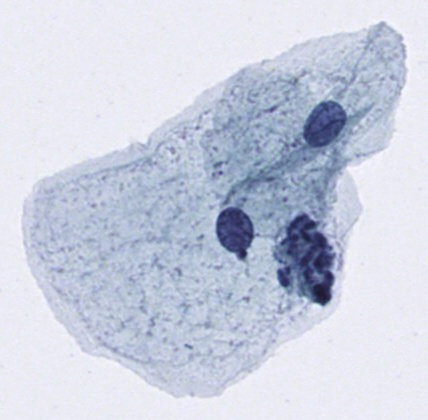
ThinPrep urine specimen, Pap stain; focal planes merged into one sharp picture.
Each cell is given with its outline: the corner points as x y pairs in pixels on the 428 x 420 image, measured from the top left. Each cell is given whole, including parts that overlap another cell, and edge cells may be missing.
Superficial squamous epithelial cell at [396 26 386 22 358 26 336 39 316 42 279 62 245 70 226 84 217 97 213 118 201 137 201 165 205 187 211 201 238 232 248 236 275 234 292 237 324 230 335 215 337 184 341 173 374 161 390 148 395 139 398 110 405 92 405 40]
Superficial squamous epithelial cell at [396 30 382 23 358 32 335 34 298 45 278 58 245 66 226 81 207 90 192 106 154 130 145 144 132 144 117 152 70 166 40 180 32 188 22 212 22 233 29 268 42 288 54 316 85 352 116 360 148 383 177 398 215 398 230 384 256 370 273 355 280 344 296 338 324 318 325 307 332 305 336 299 336 282 344 272 344 255 350 231 360 215 360 201 354 182 344 173 346 164 339 153 317 148 311 144 309 134 312 119 325 101 338 97 355 80 360 63 366 56 376 59 386 69 392 91 395 94 400 91 406 75 403 41]
Cells identified: 2 superficial squamous cells.